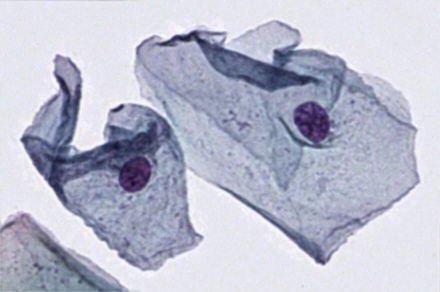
Papanicolaou-stained urine cytology from a healthy person.
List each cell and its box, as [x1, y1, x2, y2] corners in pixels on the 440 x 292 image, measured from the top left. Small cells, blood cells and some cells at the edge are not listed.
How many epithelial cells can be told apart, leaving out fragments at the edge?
Cells identified: 2 superficial squamous cells.
1. Superficial squamous epithelial cell: [134, 19, 420, 264]
2. Superficial squamous epithelial cell: [21, 52, 203, 272]